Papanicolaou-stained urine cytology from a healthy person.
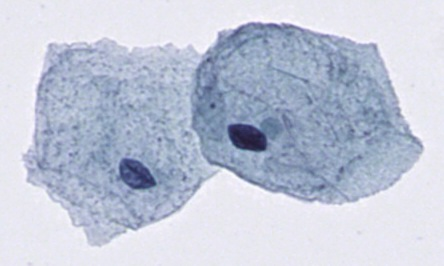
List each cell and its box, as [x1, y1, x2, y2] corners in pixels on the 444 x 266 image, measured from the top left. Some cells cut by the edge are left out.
Superficial squamous cells: [190, 23, 424, 205]; [24, 39, 232, 247]
In this view: 2 superficial squamous cells.